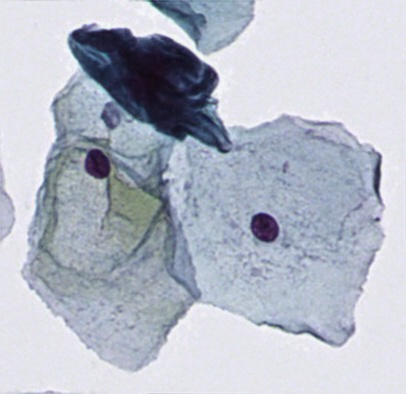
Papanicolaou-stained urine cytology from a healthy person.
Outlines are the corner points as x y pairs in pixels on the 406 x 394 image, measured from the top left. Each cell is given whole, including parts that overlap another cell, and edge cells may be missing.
Superficial squamous epithelial cell at [81 68 51 100 54 129 61 148 67 152 81 148 103 151 142 185 157 186 164 180 162 173 175 148 175 129 184 124 182 117 189 96 188 90 180 84 160 79 148 70 132 66 102 70]
Superficial squamous epithelial cell at [184 141 170 161 163 183 163 191 171 210 165 232 165 263 170 274 202 303 242 315 255 324 275 327 295 335 312 335 333 347 345 345 355 331 355 303 365 285 369 267 385 239 381 225 384 205 379 196 379 151 371 145 359 142 335 121 309 121 295 115 283 115 249 129 234 128 224 145 220 147 204 145 194 139]
Superficial squamous epithelial cell at [74 130 66 133 50 151 46 175 36 198 36 213 29 226 30 249 23 277 52 314 64 319 73 333 100 360 125 373 142 371 157 360 168 343 167 336 200 301 192 251 176 212 171 189 163 177 158 149 155 148 145 156 134 156 112 148 105 137 86 138 83 137 84 130]
In this view: 3 superficial squamous cells.